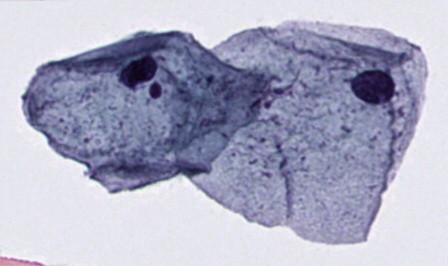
Urine cytology, liquid-based preparation, Papanicolaou stain.
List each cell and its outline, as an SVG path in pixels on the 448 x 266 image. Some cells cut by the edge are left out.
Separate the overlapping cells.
Cells identified: 2 superficial squamous cells.
1. Superficial squamous epithelial cell: d="M261 78L250 71L226 66L188 32L176 29L164 33L140 31L100 49L86 51L69 59L42 63L25 89L22 113L31 126L46 135L55 152L66 159L84 163L93 180L112 193H121L172 179L180 173L191 179L208 171L231 136L257 118L264 90Z"
2. Superficial squamous epithelial cell: d="M202 54L172 97L171 140L176 160L186 179L218 199L230 211L264 226L292 227L306 238L323 242L367 243L381 199L407 154L421 109L422 86L427 70L421 49L400 37L379 30L314 21H280L276 27H261L236 33Z"